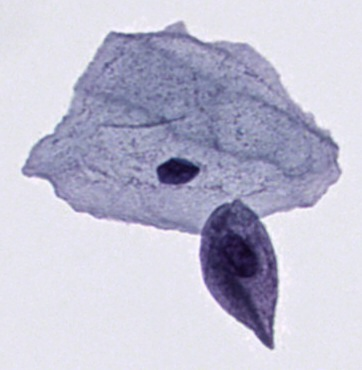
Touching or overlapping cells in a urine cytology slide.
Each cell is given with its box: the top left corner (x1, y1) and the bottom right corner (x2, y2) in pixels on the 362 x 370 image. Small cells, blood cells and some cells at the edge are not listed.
Superficial squamous cells: x1=23, y1=23, x2=341, y2=233; x1=199, y1=201, x2=279, y2=349
2 superficial squamous cells.